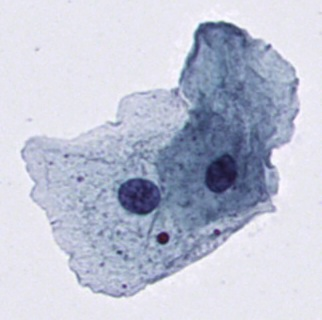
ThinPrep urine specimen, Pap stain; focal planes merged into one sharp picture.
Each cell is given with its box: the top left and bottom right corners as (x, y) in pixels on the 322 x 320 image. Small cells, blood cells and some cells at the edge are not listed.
Superficial squamous cells: (178, 18), (301, 161); (153, 105), (272, 239); (19, 85), (281, 298)
In this view: 3 superficial squamous cells.